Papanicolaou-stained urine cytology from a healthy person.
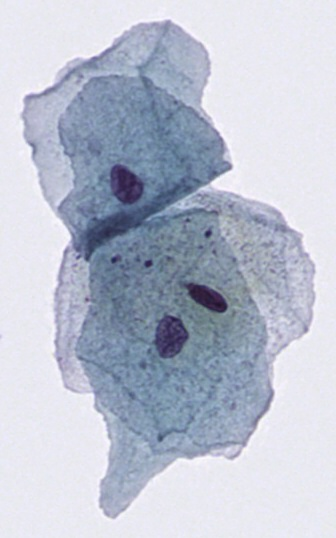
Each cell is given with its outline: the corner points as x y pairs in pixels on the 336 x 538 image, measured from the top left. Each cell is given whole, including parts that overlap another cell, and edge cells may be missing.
Superficial squamous epithelial cell at [171 21 141 23 128 29 100 55 66 63 56 76 53 86 45 91 31 93 24 99 24 137 32 149 32 160 38 171 42 194 71 231 75 241 86 249 96 248 121 231 188 197 232 170 224 140 200 105 210 73 210 57 200 43]
Superficial squamous epithelial cell at [167 206 157 212 144 214 113 230 89 257 86 277 90 297 88 312 81 328 84 386 123 417 143 440 158 449 176 450 186 454 233 454 243 449 269 409 271 384 264 363 265 330 249 294 240 259 220 220 220 213 195 202]
Superficial squamous epithelial cell at [206 176 178 177 150 199 128 208 102 212 72 232 62 249 54 288 58 366 65 383 74 391 92 399 109 423 111 452 102 497 110 512 118 517 132 508 147 483 164 467 180 458 216 452 239 439 257 424 273 404 280 356 285 349 311 330 317 316 317 285 307 245 299 230 281 210 245 200 232 189 217 184]
Cells identified: 3 superficial squamous cells.